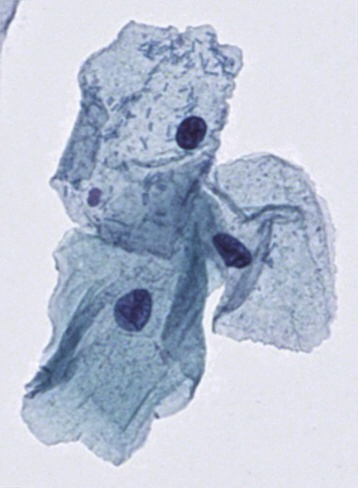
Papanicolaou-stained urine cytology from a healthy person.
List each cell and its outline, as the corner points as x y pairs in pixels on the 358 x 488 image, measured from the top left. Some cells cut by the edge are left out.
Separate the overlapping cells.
Cells identified: 3 superficial squamous cells.
1. Superficial squamous epithelial cell: [131 22 113 42 88 57 81 66 77 77 81 88 81 109 70 140 61 154 57 171 49 183 60 196 71 220 91 230 105 243 134 254 175 258 199 237 197 201 202 182 209 176 217 160 220 136 229 118 229 100 235 91 235 77 243 66 243 55 238 47 221 43 215 28 209 24 181 32 173 26 147 26]
2. Superficial squamous epithelial cell: [146 181 141 188 143 216 139 227 148 229 161 226 183 233 187 238 194 261 207 268 212 285 223 288 223 296 211 320 213 332 235 340 269 344 290 352 311 352 328 338 337 313 337 234 326 202 316 193 315 185 302 167 269 152 257 152 219 164 198 182 186 174 156 174]
3. Superficial squamous epithelial cell: [180 174 159 172 149 176 138 191 118 203 95 227 77 226 70 229 55 248 53 258 59 281 49 300 53 336 43 350 41 365 28 383 21 404 23 422 38 439 49 446 79 440 103 460 119 466 142 447 155 419 184 409 195 396 195 390 205 372 207 354 203 328 205 303 209 292 217 286 217 276 207 262 201 245 211 209 209 198 198 183]